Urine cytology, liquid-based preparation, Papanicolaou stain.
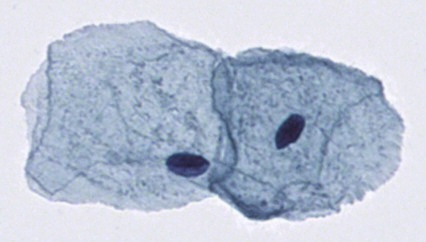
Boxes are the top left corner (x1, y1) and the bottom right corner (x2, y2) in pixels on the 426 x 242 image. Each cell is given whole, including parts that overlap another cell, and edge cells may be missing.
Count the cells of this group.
Cells identified: 2 superficial squamous cells.
- x1=21, y1=21, x2=239, y2=211: superficial squamous epithelial cell
- x1=211, y1=47, x2=405, y2=221: superficial squamous epithelial cell